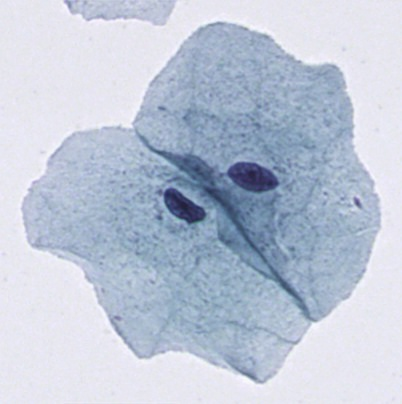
Urine cytology, liquid-based preparation, Papanicolaou stain.
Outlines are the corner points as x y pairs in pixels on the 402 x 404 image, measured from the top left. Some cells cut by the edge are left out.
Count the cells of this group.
In this view: 2 superficial squamous cells.
1. Superficial squamous epithelial cell: [206 24 181 44 166 67 156 75 145 92 145 98 134 120 133 132 145 148 178 169 186 181 219 210 219 232 225 244 248 265 275 280 290 293 309 321 319 322 352 293 365 273 375 236 379 232 379 198 372 178 360 163 353 146 353 104 348 96 347 84 337 66 303 64 283 51 269 35 228 22]
2. Superficial squamous epithelial cell: [70 135 57 148 47 163 45 173 34 182 23 200 21 209 29 243 39 250 78 264 94 286 97 298 107 312 107 318 137 357 151 358 159 353 173 351 189 352 213 365 240 373 258 384 272 379 288 354 301 342 313 318 304 299 283 273 283 262 273 244 271 209 268 204 259 198 239 193 211 166 196 156 159 152 149 146 136 131 125 126 83 130]